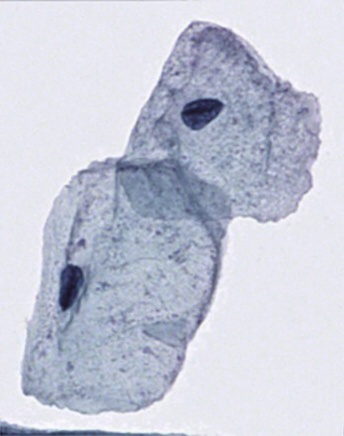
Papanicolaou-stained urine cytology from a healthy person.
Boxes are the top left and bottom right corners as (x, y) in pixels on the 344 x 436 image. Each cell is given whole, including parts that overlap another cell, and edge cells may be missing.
- (116, 21), (320, 226): superficial squamous cell
- (22, 156), (232, 414): superficial squamous cell
2 superficial squamous cells.